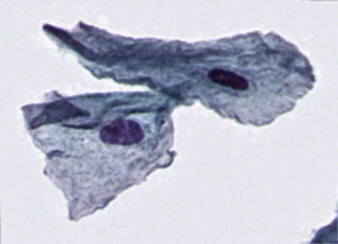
Papanicolaou-stained urine cytology from a healthy person.
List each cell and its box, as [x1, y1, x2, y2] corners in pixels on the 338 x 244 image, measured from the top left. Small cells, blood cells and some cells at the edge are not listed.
Superficial squamous epithelial cell at [43, 24, 315, 126]
Superficial squamous epithelial cell at [21, 84, 197, 220]
Cells identified: 2 superficial squamous cells.